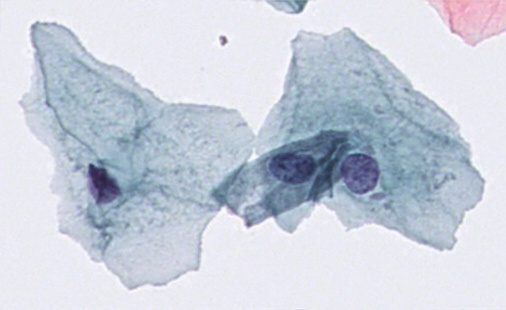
ThinPrep urine specimen, Pap stain; focal planes merged into one sharp picture.
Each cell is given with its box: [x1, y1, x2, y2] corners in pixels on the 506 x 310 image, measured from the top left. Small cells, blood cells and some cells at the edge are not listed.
Superficial squamous cells: [257, 29, 485, 251]; [21, 21, 255, 289]; [219, 129, 349, 233]
3 superficial squamous cells.